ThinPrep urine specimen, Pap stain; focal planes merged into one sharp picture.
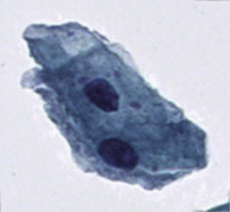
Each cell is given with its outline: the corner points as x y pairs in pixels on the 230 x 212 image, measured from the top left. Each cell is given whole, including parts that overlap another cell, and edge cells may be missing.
1. Superficial squamous epithelial cell: [25 27 23 39 29 45 32 57 42 65 43 76 48 85 55 88 65 103 67 112 80 124 93 150 100 157 133 157 157 152 166 145 169 136 165 125 167 111 158 91 146 84 126 48 120 44 111 44 100 33 91 31 78 22 55 26 32 23]
2. Superficial squamous epithelial cell: [20 80 23 88 30 88 41 96 47 116 68 140 73 160 85 172 95 172 107 180 135 184 147 190 160 190 203 169 209 160 207 136 204 131 187 120 175 104 143 80 130 54 119 44 99 38 83 52 49 66 34 68 25 73]
2 superficial squamous cells.